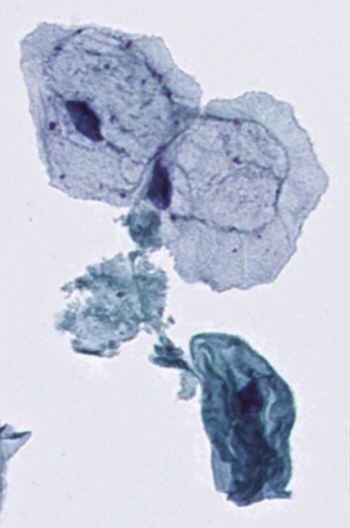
Urine cytology, liquid-based preparation, Papanicolaou stain.
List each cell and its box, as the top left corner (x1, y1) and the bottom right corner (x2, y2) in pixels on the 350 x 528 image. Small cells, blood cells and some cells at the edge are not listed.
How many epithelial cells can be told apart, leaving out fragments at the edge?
In this view: 3 superficial squamous cells.
- x1=21, y1=22, x2=203, y2=210: superficial squamous epithelial cell
- x1=143, y1=92, x2=329, y2=292: superficial squamous epithelial cell
- x1=189, y1=332, x2=297, y2=506: superficial squamous epithelial cell